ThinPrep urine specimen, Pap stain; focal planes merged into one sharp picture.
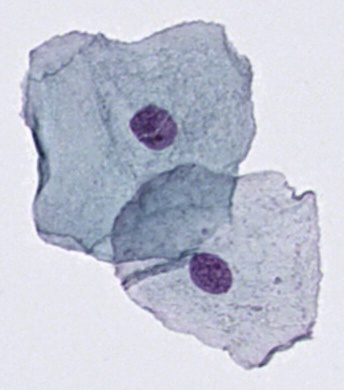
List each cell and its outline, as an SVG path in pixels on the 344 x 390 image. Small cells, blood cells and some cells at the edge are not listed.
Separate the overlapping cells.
In this view: 2 superficial squamous cells.
Superficial squamous epithelial cell at d="M224 27L218 23L188 21L158 31L140 41H113L98 33L73 31L57 35L31 51L28 72L22 79L21 115L22 121L29 127L38 152L39 184L32 205V217L36 232L44 243L86 253L101 261L160 259L166 263H178L209 240L227 221L232 207L238 167L252 146L256 135V123L252 105V63L233 47Z"
Superficial squamous epithelial cell at d="M156 175L144 183L132 201L123 208L112 229L110 255L116 262V279L126 295L142 309L152 313L166 329L176 333H188L208 346L222 349L239 366L246 369H260L271 362L276 354L310 339L314 334L318 317V296L322 284L316 195L312 191H294L280 171L228 175L189 163Z"